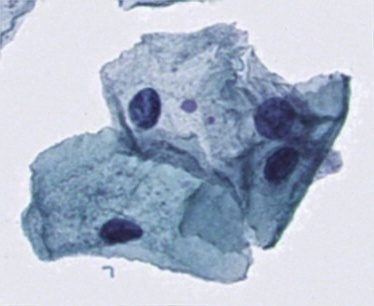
ThinPrep urine specimen, Pap stain; focal planes merged into one sharp picture.
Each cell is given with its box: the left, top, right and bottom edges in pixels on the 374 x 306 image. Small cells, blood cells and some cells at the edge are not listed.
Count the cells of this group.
Cells identified: 4 superficial squamous cells.
Superficial squamous cells: left=101, top=22, right=257, bottom=190; left=198, top=37, right=344, bottom=198; left=181, top=72, right=351, bottom=254; left=21, top=127, right=253, bottom=283